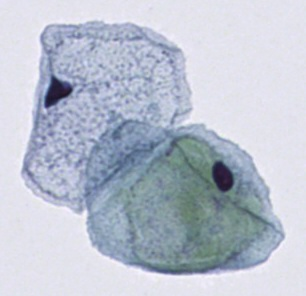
Touching or overlapping cells in a urine cytology slide.
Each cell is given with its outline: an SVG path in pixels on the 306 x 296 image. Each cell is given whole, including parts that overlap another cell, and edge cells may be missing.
- d="M151 28L135 24L111 26L91 20L75 26L53 24L42 32L43 53L39 64V83L35 90L33 130L21 170V178L32 193L48 203L83 212L103 195L140 175L172 140L178 127L188 120L193 104L185 74L184 54L175 44Z": superficial squamous cell
- d="M92 152L83 172V191L89 206L87 232L95 248L109 258H115L133 268L158 274H222L263 264L283 241L285 231L271 206L269 187L248 154L202 124L193 122L177 130H166L149 122H122L110 130Z": superficial squamous cell
Cells identified: 2 superficial squamous cells.